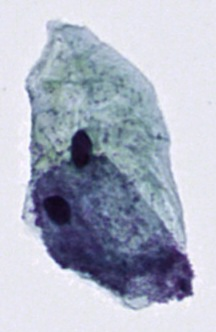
ThinPrep urine specimen, Pap stain; focal planes merged into one sharp picture.
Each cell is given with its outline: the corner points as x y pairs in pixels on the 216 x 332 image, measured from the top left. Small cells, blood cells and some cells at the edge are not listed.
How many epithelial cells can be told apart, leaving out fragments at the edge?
Cells identified: 2 superficial squamous cells.
Superficial squamous cell at [52 20 48 23 46 48 26 79 26 92 32 106 30 157 34 175 28 188 29 194 43 210 48 229 80 248 110 254 128 268 144 272 184 248 182 208 172 180 168 158 170 139 158 107 156 93 139 69 112 47 97 39 90 30 68 22]
Superficial squamous cell at [31 180 24 202 25 223 41 236 51 256 60 266 73 270 90 282 96 282 132 310 144 310 153 304 186 300 193 296 194 272 185 250 175 242 157 216 111 163 96 160 81 168 55 168]